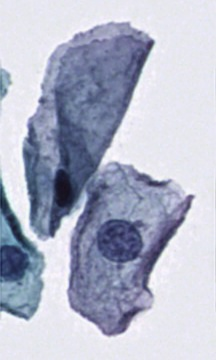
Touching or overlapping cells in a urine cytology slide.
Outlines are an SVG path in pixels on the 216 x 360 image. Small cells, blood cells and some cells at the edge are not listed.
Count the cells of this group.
Cells identified: 2 superficial squamous cells.
Superficial squamous epithelial cell at d="M130 24L112 22L84 30L60 45L50 55L42 82L40 101L36 112L30 116L26 138L22 142L24 177L30 199L28 224L40 239L48 240L54 237L62 218L76 208L127 110L140 70L152 48L151 38Z"
Superficial squamous epithelial cell at d="M110 162L104 164L88 182L84 210L70 237L68 300L74 312L99 327L106 336H118L132 324L133 319L154 306V295L149 287L152 268L186 218L192 198L175 181L154 180L136 168Z"